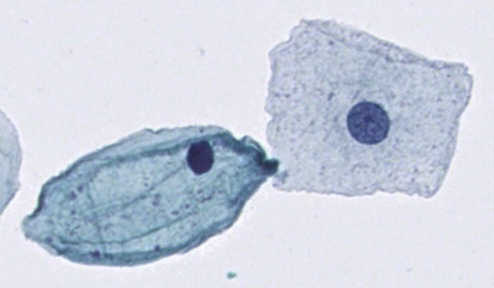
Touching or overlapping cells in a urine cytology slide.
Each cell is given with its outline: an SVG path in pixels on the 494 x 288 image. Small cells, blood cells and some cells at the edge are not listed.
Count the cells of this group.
In this view: 2 superficial squamous cells.
Superficial squamous epithelial cell at d="M299 22L290 37L273 48L269 56L271 77L265 110L271 118L267 125V141L273 156L267 162V175L273 188L284 192L303 190L345 196H367L373 192H400L424 198L435 195L455 154L459 120L473 90L471 72L467 66L457 62L424 58L387 40L373 37L363 30L333 20Z"
Superficial squamous epithelial cell at d="M277 161L265 154L255 138H235L229 130L219 126H185L157 130L142 128L131 136L87 154L69 166L63 174L45 182L39 194L37 208L21 222V231L49 254L67 258L75 264L146 266L162 258L188 252L229 229L237 222L242 208L253 192L275 174Z"